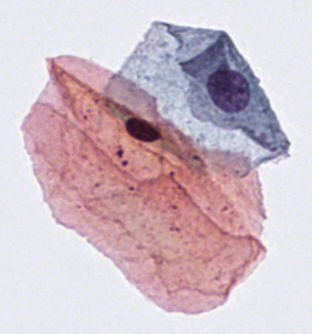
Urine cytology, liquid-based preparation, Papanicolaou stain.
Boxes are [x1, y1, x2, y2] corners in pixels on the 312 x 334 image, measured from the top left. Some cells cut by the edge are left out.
Superficial squamous cell at [106, 21, 290, 181]
Superficial squamous cell at [22, 55, 268, 315]
Cells identified: 2 superficial squamous cells.